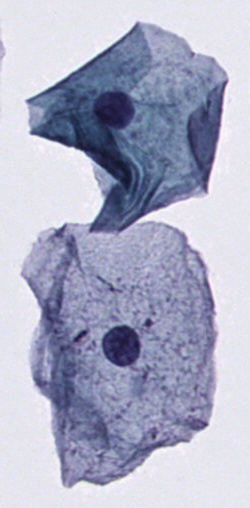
ThinPrep urine specimen, Pap stain; focal planes merged into one sharp picture.
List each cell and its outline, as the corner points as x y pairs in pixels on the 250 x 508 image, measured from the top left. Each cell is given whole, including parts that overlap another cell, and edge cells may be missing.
1. Superficial squamous cell: [153 24 135 25 111 48 44 93 33 96 27 104 29 129 35 136 81 149 95 162 95 178 105 197 105 204 91 228 98 234 114 234 131 226 147 212 161 210 190 198 199 198 205 195 209 188 209 175 219 143 223 91 227 86 227 75 211 56 195 53 182 38]
2. Superficial squamous cell: [169 225 145 220 116 230 81 224 49 228 38 236 21 268 21 275 41 304 41 320 32 338 29 363 35 386 53 405 51 428 61 463 61 478 66 488 75 486 81 480 94 484 108 484 121 480 142 465 155 449 190 441 197 432 207 427 211 420 217 386 217 324 215 302 209 288 209 272 206 262 190 246 182 231]
2 superficial squamous cells.